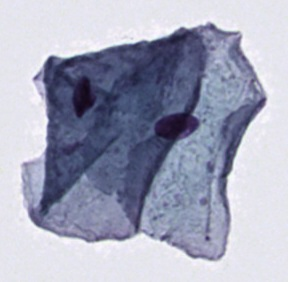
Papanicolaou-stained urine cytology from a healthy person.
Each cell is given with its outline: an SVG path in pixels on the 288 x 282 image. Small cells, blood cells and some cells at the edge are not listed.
- d="M207 22L190 34L159 36L154 40L136 67L118 80L111 95L98 106V118L86 139L85 156L86 170L94 187L106 196L114 194L135 229L160 243L181 249L188 257L218 261L226 251L232 226L228 187L237 151L253 123L267 106L268 96L255 67L242 51L244 33L226 31Z": superficial squamous epithelial cell
- d="M197 29H180L162 39L83 53L70 59L53 55L47 60L34 79V87L42 93L48 114L46 151L42 158L26 161L22 166L24 205L30 219L39 227L62 237L91 242L110 239L120 241L129 239L137 233L142 203L168 149L194 125L193 109L208 60V49Z": superficial squamous epithelial cell
Cells identified: 2 superficial squamous cells.